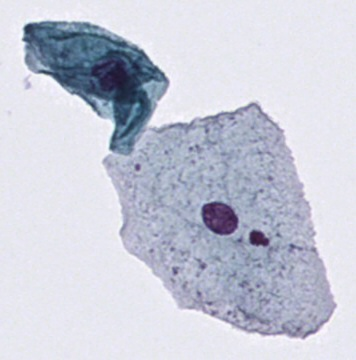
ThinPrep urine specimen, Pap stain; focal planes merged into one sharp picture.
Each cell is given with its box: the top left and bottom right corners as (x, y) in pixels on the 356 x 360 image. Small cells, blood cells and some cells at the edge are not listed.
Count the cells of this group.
Cells identified: 2 superficial squamous cells.
Superficial squamous cells: (22, 20), (170, 154); (102, 102), (336, 338)